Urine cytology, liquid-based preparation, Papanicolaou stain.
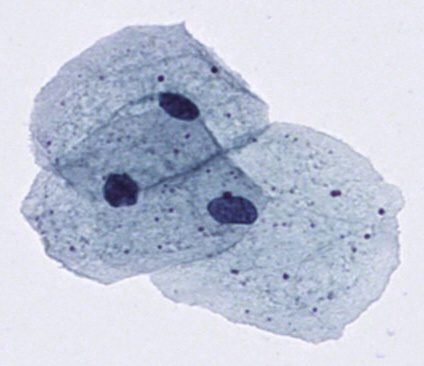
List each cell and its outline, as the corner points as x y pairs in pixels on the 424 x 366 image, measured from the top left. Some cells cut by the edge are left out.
- [270 113 268 105 252 93 244 79 226 67 209 48 195 40 184 24 135 25 102 38 82 55 62 65 58 74 36 96 30 117 30 144 36 163 44 170 64 179 78 192 99 195 118 205 126 205 153 190 182 184 228 153 238 151 260 135 269 123]: superficial squamous epithelial cell
- [203 122 184 119 162 107 120 111 96 127 76 147 63 153 51 166 43 168 33 181 20 208 25 220 40 236 47 255 82 278 94 279 99 283 116 283 133 275 144 275 160 268 202 260 225 247 239 226 242 207 250 200 252 187]: superficial squamous epithelial cell
- [140 196 132 213 138 233 148 245 152 266 150 278 159 292 175 302 212 309 236 323 256 326 264 331 309 343 325 343 341 336 344 327 382 295 400 263 397 217 404 205 401 193 394 185 385 182 367 158 352 147 326 133 304 126 269 123 230 150 214 155 198 167 170 175]: superficial squamous epithelial cell
In this view: 3 superficial squamous cells.